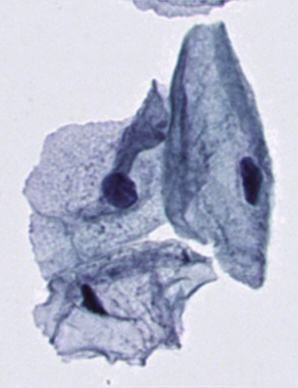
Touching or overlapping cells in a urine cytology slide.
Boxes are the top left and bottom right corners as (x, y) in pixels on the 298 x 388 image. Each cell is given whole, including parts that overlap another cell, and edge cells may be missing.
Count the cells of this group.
In this view: 3 superficial squamous cells.
1. Superficial squamous cell: (163, 22), (275, 288)
2. Superficial squamous cell: (23, 80), (201, 284)
3. Superficial squamous cell: (33, 238), (217, 366)